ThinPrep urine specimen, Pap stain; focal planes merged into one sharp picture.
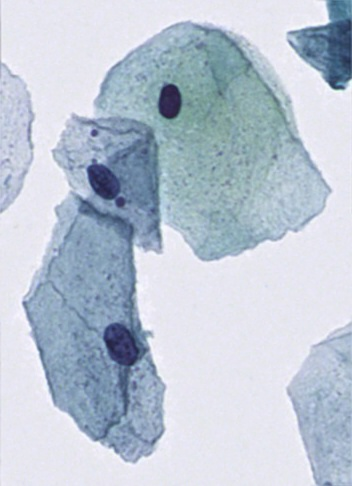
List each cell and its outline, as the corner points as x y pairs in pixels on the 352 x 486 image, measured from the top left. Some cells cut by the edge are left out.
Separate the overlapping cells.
4 superficial squamous cells.
1. Superficial squamous epithelial cell: [289 32 286 37 289 45 305 62 320 71 332 89 343 90 348 86 351 78 351 18 348 14 338 13 325 25]
2. Superficial squamous epithelial cell: [186 21 170 25 128 53 107 73 93 107 94 118 91 119 98 144 96 170 100 179 116 193 127 209 156 214 166 226 186 239 198 258 204 261 217 261 222 257 244 253 262 241 278 241 291 231 300 230 324 209 332 190 307 153 296 126 291 99 268 59 242 35 210 23]
3. Superficial squamous epithelial cell: [68 117 62 137 52 151 52 157 64 169 72 193 82 201 88 215 124 235 138 248 158 253 162 247 158 196 160 161 154 137 140 122 126 117]
4. Superficial squamous epithelial cell: [72 193 56 207 56 223 44 261 35 273 22 305 32 329 32 339 40 351 50 397 57 408 66 411 90 438 110 447 127 462 136 463 154 451 164 431 166 386 157 373 150 353 149 333 142 326 138 315 134 242 128 223 118 213 78 193]